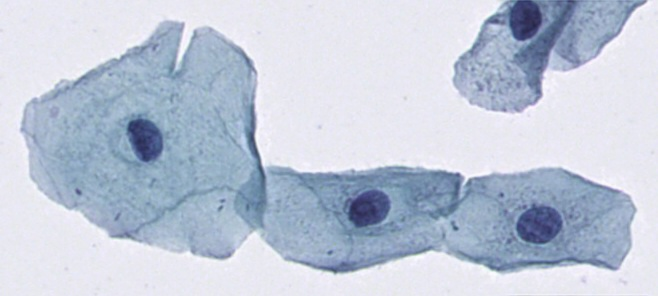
Touching or overlapping cells in a urine cytology slide.
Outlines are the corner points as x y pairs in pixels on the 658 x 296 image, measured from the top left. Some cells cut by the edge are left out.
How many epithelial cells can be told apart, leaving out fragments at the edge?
In this view: 3 superficial squamous cells.
- [25 106 21 130 29 150 29 173 33 182 51 199 66 208 80 211 111 237 135 240 171 252 193 252 204 258 227 260 263 221 267 210 267 184 255 138 257 71 251 58 240 47 208 26 201 26 193 32 193 38 178 66 176 61 183 24 179 20 168 20 142 45 129 49 114 60 106 61 79 80 62 80 53 90]: superficial squamous cell
- [233 206 241 219 260 233 262 239 271 244 287 262 344 274 365 270 397 258 443 249 445 224 459 204 463 176 455 172 405 166 301 174 284 166 270 166 260 169 241 188]: superficial squamous cell
- [441 223 441 249 463 262 481 264 493 272 514 274 523 270 546 270 573 264 590 264 603 270 615 270 631 248 631 221 635 216 635 205 623 191 595 183 563 168 536 168 513 174 486 174 470 178 463 184 455 208]: superficial squamous cell